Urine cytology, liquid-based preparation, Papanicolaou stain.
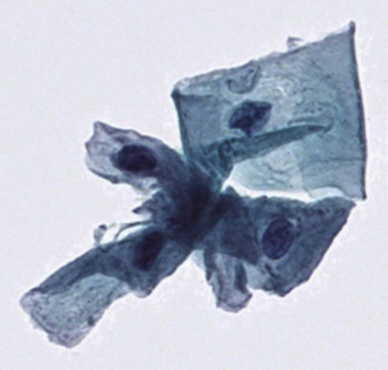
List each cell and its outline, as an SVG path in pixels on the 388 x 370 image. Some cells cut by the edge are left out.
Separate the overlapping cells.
4 superficial squamous cells.
1. Superficial squamous cell: d="M354 24L348 23L322 41L308 43L289 53L264 55L234 69H218L186 77L177 82L172 90V99L178 111L182 149L186 158L220 181L232 177L238 185L256 191L306 192L310 195L340 193L355 201L364 200L368 144L354 53Z"
2. Superficial squamous cell: d="M85 145L86 165L94 175L111 183L130 185L148 197L138 210V214L146 217L148 205L178 211L197 209L208 203L222 184L216 175L188 161L161 140L133 129L96 123Z"
3. Superficial squamous cell: d="M146 207L163 234L180 246L187 260L199 267L217 308L223 313L238 314L249 304L251 293L254 291H260L266 297L284 298L301 287L318 270L333 241L342 232L352 205L339 199L311 205H295L285 200H247L179 188L155 194Z"
4. Superficial squamous cell: d="M234 198H222L204 184L191 182L177 185L138 206L134 211L135 216L143 219L156 217L157 220L87 254L77 256L24 294L20 303L32 327L47 336L52 345L66 350L75 349L92 334L112 304L128 295L140 300L146 299L158 284L180 270L192 250L232 206Z"